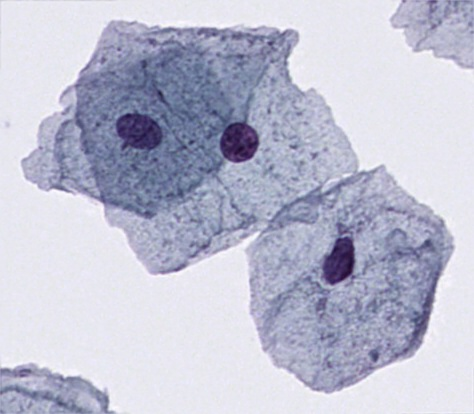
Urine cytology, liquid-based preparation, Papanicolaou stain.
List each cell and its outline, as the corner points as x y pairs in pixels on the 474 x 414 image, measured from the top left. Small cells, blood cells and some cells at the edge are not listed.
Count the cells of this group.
Cells identified: 3 superficial squamous cells.
Superficial squamous epithelial cell at [77 81 79 101 75 106 75 118 81 130 84 150 95 171 107 221 124 230 129 244 146 270 154 275 181 271 195 261 240 244 257 232 265 233 313 221 321 211 323 197 328 188 337 181 359 173 357 155 334 121 326 101 318 92 305 91 291 81 287 58 299 41 298 33 292 29 278 31 273 27 240 25 229 29 153 29 131 21 115 21 109 24 102 34 93 58]
Superficial squamous epithelial cell at [281 40 220 36 164 42 81 74 60 95 58 108 38 131 28 155 20 165 20 171 42 192 102 204 141 219 161 218 192 188 213 180 234 166 227 170 234 152 248 133 258 89 272 69]
Superficial squamous epithelial cell at [385 167 361 171 347 179 329 183 316 193 287 205 247 249 251 316 259 331 264 351 273 364 293 373 303 384 320 393 335 393 350 387 373 371 391 363 405 361 416 353 429 327 437 283 454 252 455 241 443 219 400 188]